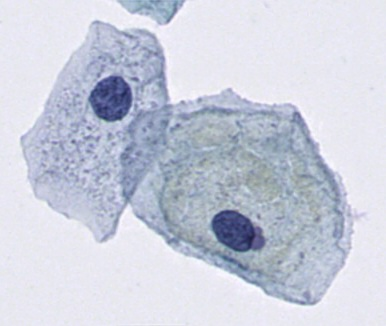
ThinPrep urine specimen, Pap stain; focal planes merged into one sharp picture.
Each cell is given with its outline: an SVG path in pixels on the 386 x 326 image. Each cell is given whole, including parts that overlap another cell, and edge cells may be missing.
- d="M96 21L89 27L84 43L61 71L41 117L23 137L21 147L27 160L31 187L38 198L65 217L87 226L98 242L107 243L117 233L121 215L133 193L161 155L171 123V104L165 53L156 36L139 27L121 31L113 25Z": superficial squamous cell
- d="M138 114L131 125L129 142L121 159L119 172L123 195L137 217L158 233L174 251L225 269L261 287L271 297L298 305L319 303L336 274L345 265L351 251L353 212L347 204L342 180L321 159L317 143L297 107L289 103H251L237 97L232 90L225 89L216 95Z": superficial squamous cell
2 superficial squamous cells.